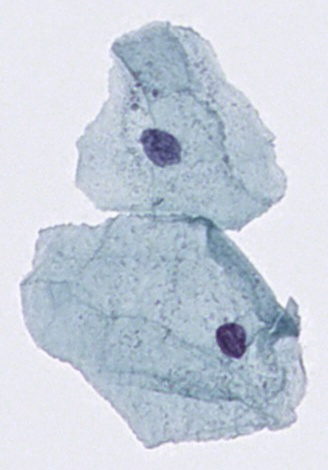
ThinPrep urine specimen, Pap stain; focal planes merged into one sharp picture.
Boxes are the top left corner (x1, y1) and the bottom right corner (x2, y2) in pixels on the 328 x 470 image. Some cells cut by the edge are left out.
Superficial squamous cells: x1=76, y1=21, x2=286, y2=231; x1=20, y1=213, x2=308, y2=447
In this view: 2 superficial squamous cells.